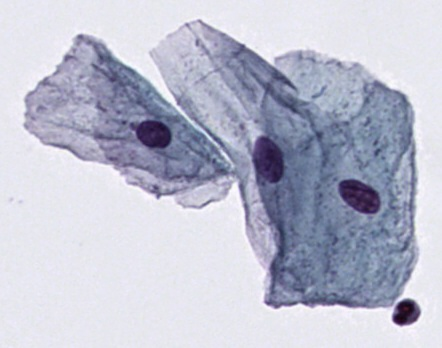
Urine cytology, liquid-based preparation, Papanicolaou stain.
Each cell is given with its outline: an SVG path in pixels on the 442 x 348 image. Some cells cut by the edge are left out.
- d="M26 95L23 126L29 134L47 146L67 149L87 162H103L117 168L129 184L152 196L172 198L185 208H203L226 197L239 178L231 160L203 130L174 109L152 83L119 62L101 40L88 34L75 38L57 70Z": superficial squamous epithelial cell
- d="M193 20L159 42L152 50L151 58L178 106L218 150L224 152L225 170L239 185L245 205L247 238L255 256L267 268L265 297L276 304H304L335 265L348 262L360 253L366 241L375 235L398 203H409L413 200L415 193L397 181L401 167L413 159V146L410 144L382 150L373 142L370 128L363 131L357 129L346 116L344 110L357 104L363 86L371 77L361 65L354 62L332 65L326 56H316L307 60L308 67L321 75L325 81L327 99L333 104L326 108L307 97L276 65L272 66L260 55L199 20Z": superficial squamous epithelial cell
- d="M278 55L272 60L253 133V176L276 243L275 256L259 291V306L263 310L310 307L315 310L342 312L392 308L402 298L407 283L417 268L412 221L416 212L414 172L417 168L419 145L412 138L414 109L411 100L404 93L392 90L368 68L356 63L306 50Z": superficial squamous epithelial cell
Cells identified: 3 superficial squamous cells.